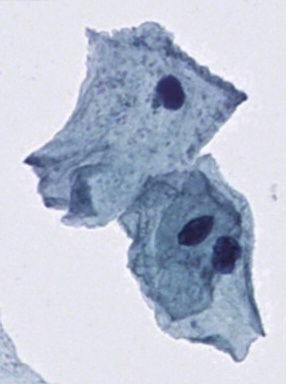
Urine cytology, liquid-based preparation, Papanicolaou stain.
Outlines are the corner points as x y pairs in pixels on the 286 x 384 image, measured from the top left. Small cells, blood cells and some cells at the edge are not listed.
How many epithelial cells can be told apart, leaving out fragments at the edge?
In this view: 2 superficial squamous cells.
1. Superficial squamous epithelial cell: [159 23 147 22 135 28 123 28 113 32 87 32 87 74 81 86 76 110 55 138 29 155 25 161 39 177 39 192 45 206 63 212 63 222 69 226 100 228 113 219 123 218 128 214 140 214 151 220 160 219 182 194 197 158 209 140 217 134 233 110 247 99 243 91 212 74 185 54 172 34]
2. Superficial squamous epithelial cell: [203 154 183 174 157 174 151 177 135 202 119 216 120 224 133 241 127 254 127 266 137 280 146 302 155 312 155 319 164 333 180 340 213 346 234 361 243 362 251 350 251 344 265 334 255 300 253 280 255 221 245 196 224 181 214 158]